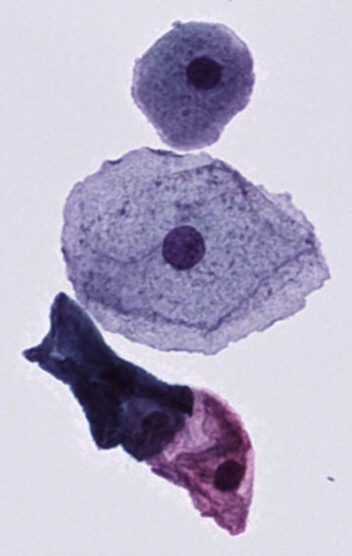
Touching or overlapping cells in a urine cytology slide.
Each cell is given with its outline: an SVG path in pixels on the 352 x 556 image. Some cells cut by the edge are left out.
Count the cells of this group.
Cells identified: 4 superficial squamous cells.
Superficial squamous cell at d="M223 24H175L134 64L132 98L163 141L175 150L191 152L209 147L221 136L225 125L250 102L254 86L252 56L248 46Z"
Superficial squamous cell at d="M64 205L62 254L66 260L68 278L76 290L79 302L100 327L126 336L130 342L151 346L156 350L216 354L230 342H235L250 332L264 330L277 320L300 312L306 304L308 294L330 277L328 264L322 255L312 224L288 194H271L248 182L230 165L215 160L204 152L176 154L156 148H136L118 160L106 161L96 173L76 184Z"
Superficial squamous cell at d="M55 296L50 336L39 345L27 348L23 353L25 361L61 380L74 393L96 447L112 448L121 445L137 463L151 462L173 441L187 414H194L192 388L184 382L166 383L144 368L119 357L108 348L92 319L76 307L70 297Z"
Superficial squamous cell at d="M140 385L127 400L123 434L130 447L142 454L157 475L184 488L191 495L202 518L214 520L232 537H237L242 532L254 495V450L240 416L229 403L220 399V395L192 383L175 386Z"